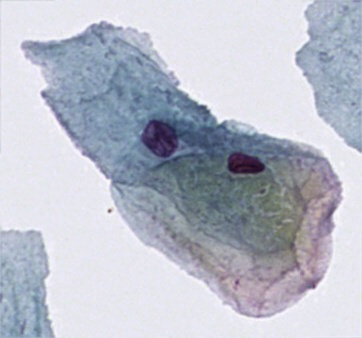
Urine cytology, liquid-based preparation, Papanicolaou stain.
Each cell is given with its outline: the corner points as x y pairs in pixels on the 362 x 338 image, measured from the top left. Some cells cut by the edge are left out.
Superficial squamous cell at [22 45 24 54 43 72 47 84 41 91 41 97 51 107 59 125 64 128 73 145 115 183 167 185 183 189 214 179 223 172 225 144 213 115 183 93 178 79 167 69 151 45 148 35 111 23 95 23 73 38 60 41 27 41]
Superficial squamous cell at [156 109 150 115 145 129 122 151 111 186 112 194 130 229 145 245 171 261 186 276 209 286 216 297 242 316 278 315 318 286 332 261 333 239 336 233 335 214 343 203 341 184 325 155 305 142 260 137 253 127 243 121 227 119 213 126 202 126 172 110]
In this view: 2 superficial squamous cells.